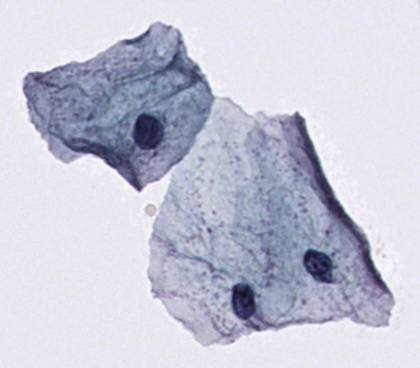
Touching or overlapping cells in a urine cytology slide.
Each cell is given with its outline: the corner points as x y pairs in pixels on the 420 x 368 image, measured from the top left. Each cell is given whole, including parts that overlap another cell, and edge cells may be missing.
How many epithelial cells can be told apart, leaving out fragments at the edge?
In this view: 2 superficial squamous cells.
- [163 22 154 23 140 36 116 42 86 62 70 62 54 70 30 72 26 76 22 89 28 102 28 118 46 140 51 153 60 161 68 164 82 156 95 156 121 173 135 189 142 190 164 177 187 154 210 117 214 96 209 82 199 67 190 60 178 30]: superficial squamous epithelial cell
- [216 99 208 119 191 147 170 174 170 186 154 221 150 235 148 264 152 296 195 339 206 346 232 344 249 332 279 330 294 324 324 324 350 320 362 326 381 328 389 323 394 296 374 266 370 256 370 245 363 232 349 219 335 198 322 172 302 116 250 116 232 100]: superficial squamous epithelial cell